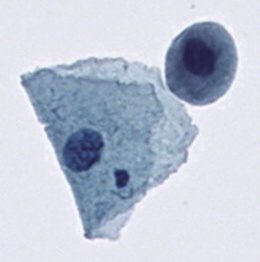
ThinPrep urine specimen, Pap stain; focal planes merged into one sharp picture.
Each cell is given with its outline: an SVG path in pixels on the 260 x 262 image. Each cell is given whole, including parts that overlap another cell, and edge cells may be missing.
1. Urothelial cell: d="M214 21L192 24L177 34L168 47L164 60V79L169 90L185 103H214L230 89L236 76V43L230 33Z"
2. Superficial squamous epithelial cell: d="M24 74L22 83L34 105L38 121L46 128L58 162L72 187L85 235L90 239H118L140 199L152 187L166 181L183 166L188 158V147L197 135L198 127L188 117L183 104L168 93L159 71L148 64L121 57H92L78 60L71 65L34 69Z"
Cells identified: 1 superficial squamous cell and 1 urothelial cell.